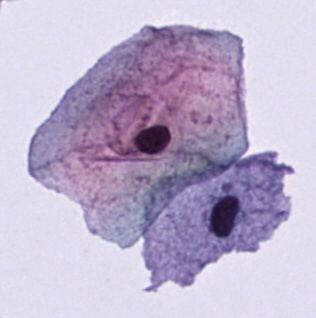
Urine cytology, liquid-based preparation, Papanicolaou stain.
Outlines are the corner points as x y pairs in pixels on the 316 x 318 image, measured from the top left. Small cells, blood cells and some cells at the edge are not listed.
1. Superficial squamous epithelial cell: [237 35 229 31 198 29 189 25 147 25 113 47 70 87 52 115 32 135 28 147 29 174 44 186 78 203 84 210 87 227 96 236 123 249 137 244 154 219 180 191 216 176 239 160 248 149 244 45]
2. Superficial squamous epithelial cell: [292 169 281 163 272 151 250 155 237 161 226 161 212 155 196 155 186 158 159 179 150 189 146 199 146 226 142 244 142 257 150 273 151 287 156 289 168 281 188 287 196 281 204 268 232 251 258 251 290 217 292 203 286 195 284 181 292 175]
2 superficial squamous cells.